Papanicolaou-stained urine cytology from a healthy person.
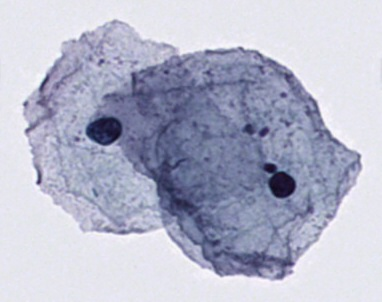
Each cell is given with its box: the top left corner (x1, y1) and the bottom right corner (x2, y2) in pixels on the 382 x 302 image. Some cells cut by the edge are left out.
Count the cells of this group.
In this view: 2 superficial squamous cells.
Superficial squamous cells: x1=22, y1=20, x2=266, y2=235; x1=89, y1=46, x2=361, y2=281